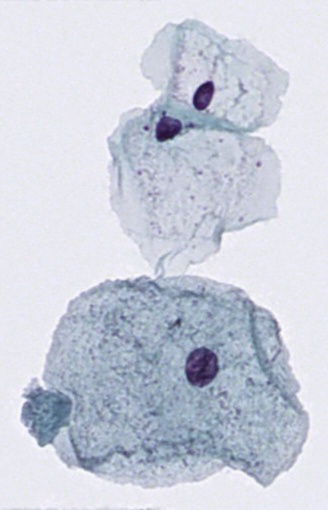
ThinPrep urine specimen, Pap stain; focal planes merged into one sharp picture.
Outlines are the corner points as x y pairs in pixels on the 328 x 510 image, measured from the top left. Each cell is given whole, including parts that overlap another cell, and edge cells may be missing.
- [160 29 142 59 142 72 148 79 156 80 157 64 163 61 166 74 161 86 165 92 183 95 188 86 196 86 190 99 192 109 213 127 235 133 251 133 261 130 276 119 280 109 280 97 289 83 288 73 271 62 265 54 242 39 221 36 196 19 183 21 178 25 166 25]: superficial squamous epithelial cell
- [164 93 148 108 130 109 122 115 117 129 108 139 108 147 112 153 108 171 110 203 124 233 138 245 144 259 157 274 175 275 197 266 215 254 225 231 237 231 252 223 276 217 276 203 280 194 280 163 276 153 265 140 250 134 249 129 226 117 196 107 176 94]: superficial squamous epithelial cell
- [71 301 64 317 56 325 42 375 46 391 62 400 62 425 53 435 51 443 60 459 68 466 86 469 115 483 128 483 145 489 163 489 176 483 200 481 225 467 243 471 266 487 294 465 310 431 308 413 298 398 300 385 292 373 290 354 284 345 279 322 271 312 252 303 240 288 195 275 154 279 141 275 132 279 110 279]: superficial squamous epithelial cell
Cells identified: 3 superficial squamous cells.